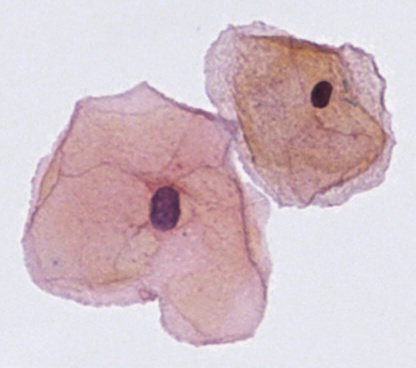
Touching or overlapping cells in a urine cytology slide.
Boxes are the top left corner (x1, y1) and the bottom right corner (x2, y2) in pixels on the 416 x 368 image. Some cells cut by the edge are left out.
- x1=204, y1=22, x2=396, y2=208: superficial squamous cell
- x1=22, y1=82, x2=272, y2=346: superficial squamous cell
In this view: 2 superficial squamous cells.